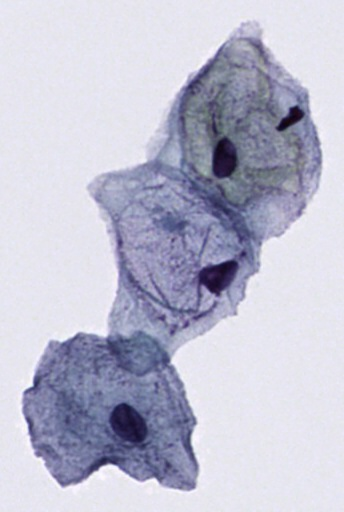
Papanicolaou-stained urine cytology from a healthy person.
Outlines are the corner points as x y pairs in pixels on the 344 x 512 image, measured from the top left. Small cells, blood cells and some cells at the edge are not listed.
Superficial squamous epithelial cell at [250 20 240 24 220 50 182 86 173 100 166 120 149 140 146 156 148 165 154 172 206 206 227 229 250 242 260 244 263 240 282 234 306 210 320 184 322 149 311 118 307 91 274 58 262 40 261 26]
Superficial squamous epithelial cell at [158 162 147 162 96 176 88 186 90 196 96 200 100 216 108 228 108 237 118 268 118 290 108 314 108 346 123 369 131 374 146 374 156 369 184 342 200 336 218 320 235 313 244 299 248 280 260 267 262 237 248 228 238 212 214 189 192 181]
Superficial squamous epithelial cell at [50 343 37 364 32 386 22 396 22 412 30 428 32 448 44 460 50 474 61 485 74 486 100 467 113 464 139 482 154 480 173 490 192 492 198 483 198 462 192 449 192 432 196 428 197 418 188 404 182 380 169 362 169 353 156 338 144 332 110 334 109 338 81 332 65 342 55 340]
Cells identified: 3 superficial squamous cells.